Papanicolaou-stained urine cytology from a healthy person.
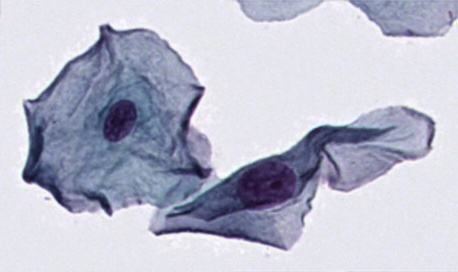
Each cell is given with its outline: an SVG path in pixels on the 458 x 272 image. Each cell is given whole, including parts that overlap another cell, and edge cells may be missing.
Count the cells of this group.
In this view: 2 superficial squamous cells.
Superficial squamous epithelial cell at d="M105 24L101 27L98 40L89 50L64 65L59 76L44 93L24 102L31 150L23 170V179L29 184L46 189L59 204L77 213L113 214L122 208L139 204H149L155 208L181 204L217 180L211 166V144L202 132L191 125L193 112L204 96L205 88L181 56L153 30H116Z"
Superficial squamous epithelial cell at d="M435 126L419 111L393 107L362 114L346 127H316L286 151L252 160L224 179L216 178L208 164L193 159L185 164L177 184L154 207L148 228L155 236L171 232L198 233L239 242H254L283 250L291 249L302 235L303 220L311 211L310 205L317 187L325 186L340 193L354 192L387 175L394 166L403 161L417 162L424 159L431 152Z"